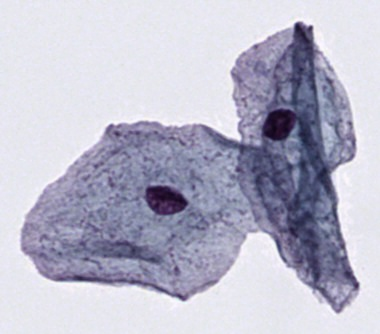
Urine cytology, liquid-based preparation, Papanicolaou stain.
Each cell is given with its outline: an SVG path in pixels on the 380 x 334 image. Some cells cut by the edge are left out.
Superficial squamous epithelial cell at d="M296 21L290 29L274 33L246 50L233 65L230 74L232 99L238 111V137L242 142L238 153V179L242 191L250 201L257 229L267 233L274 240L280 258L296 277L310 287L319 300L341 313L355 300L360 292V285L350 267L346 244L340 231L338 193L333 185L332 173L338 165H344L355 158L356 133L350 100L337 73L316 46L310 27L303 21Z"
Superficial squamous epithelial cell at d="M114 123L105 129L93 148L79 156L59 180L49 184L41 192L24 222L20 245L39 273L52 281H89L112 287L132 285L186 301L216 285L235 263L246 235L252 231L264 229L286 175V164L265 147L238 143L203 123L177 127L157 121Z"
In this view: 2 superficial squamous cells.